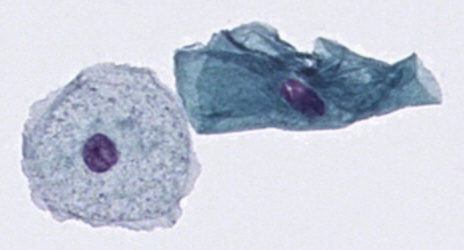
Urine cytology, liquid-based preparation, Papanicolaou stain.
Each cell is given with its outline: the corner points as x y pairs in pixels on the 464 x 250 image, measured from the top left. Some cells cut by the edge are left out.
- [173 58 176 91 193 129 202 135 254 129 341 129 396 109 416 105 438 105 442 101 440 86 417 55 396 63 384 63 353 53 340 43 325 37 317 38 312 44 311 52 305 53 284 40 272 26 258 21 240 25 236 29 220 31 206 45 192 43 181 47]: superficial squamous epithelial cell
- [33 104 22 131 22 169 30 183 30 195 36 207 48 211 57 221 77 219 93 227 116 225 134 231 153 231 174 227 182 215 180 202 194 187 200 173 200 165 194 153 192 134 184 107 172 89 153 70 120 63 94 65 79 72 66 86]: superficial squamous epithelial cell
Cells identified: 2 superficial squamous cells.